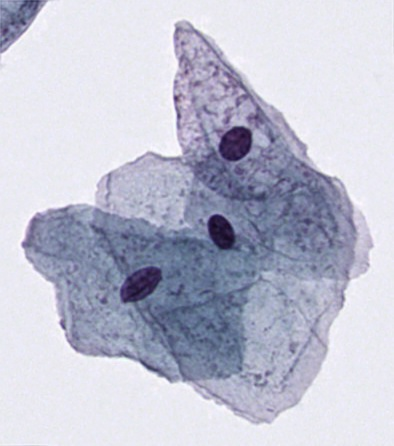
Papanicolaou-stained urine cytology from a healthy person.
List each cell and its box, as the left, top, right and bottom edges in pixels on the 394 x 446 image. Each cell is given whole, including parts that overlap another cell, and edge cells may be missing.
Superficial squamous cells: left=173, top=19, right=373, bottom=279; left=89, top=153, right=371, bottom=425; left=23, top=204, right=245, bottom=383
Cells identified: 3 superficial squamous cells.